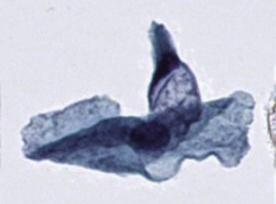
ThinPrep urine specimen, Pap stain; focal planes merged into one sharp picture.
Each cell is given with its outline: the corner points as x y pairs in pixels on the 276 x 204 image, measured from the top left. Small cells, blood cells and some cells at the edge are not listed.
1. Superficial squamous cell: [153 21 148 30 148 39 156 68 147 94 149 131 162 152 172 152 204 115 204 100 201 95 202 87 184 65 172 34 166 26]
2. Superficial squamous cell: [255 98 239 91 215 101 178 104 154 114 119 117 121 108 114 100 102 97 86 98 32 117 22 133 22 149 25 157 32 160 54 158 64 165 77 163 90 171 113 176 140 176 145 173 157 183 172 178 185 159 202 162 214 155 228 170 236 169 251 152 249 138]
2 superficial squamous cells.